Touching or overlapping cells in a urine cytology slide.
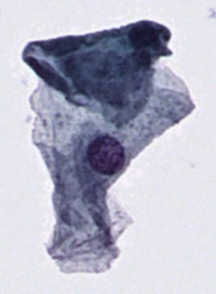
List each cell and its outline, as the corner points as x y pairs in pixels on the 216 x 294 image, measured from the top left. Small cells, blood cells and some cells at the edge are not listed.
1. Superficial squamous epithelial cell: [170 33 163 25 138 21 118 29 84 35 66 35 48 41 32 41 24 47 22 61 44 83 57 87 74 101 94 105 108 120 123 123 141 110 152 93 157 64 168 54]
2. Superficial squamous epithelial cell: [148 53 130 53 117 58 115 51 106 50 58 57 41 76 39 87 29 97 29 103 35 111 31 128 32 145 40 154 54 184 52 200 55 225 43 248 62 273 99 275 112 268 118 259 118 240 121 234 133 225 133 218 107 192 123 179 132 161 151 142 184 120 194 109 186 84 173 77]
Cells identified: 2 superficial squamous cells.